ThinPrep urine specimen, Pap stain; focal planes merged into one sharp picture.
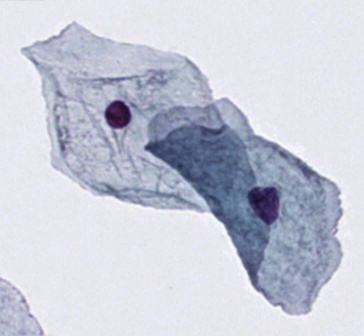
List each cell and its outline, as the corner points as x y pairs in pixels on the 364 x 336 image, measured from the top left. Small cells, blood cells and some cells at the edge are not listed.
Superficial squamous cell at [22 50 40 72 51 145 50 162 58 172 70 176 88 192 161 210 210 211 218 216 248 190 252 171 242 138 214 102 206 77 188 58 148 46 122 44 100 38 74 22 58 36 32 43]
Superficial squamous cell at [157 119 150 138 151 151 173 167 202 196 209 210 223 223 256 290 269 303 282 308 286 314 306 316 319 290 330 280 342 259 342 246 336 238 338 223 342 218 339 187 287 150 255 135 242 112 226 98 216 100 208 106 171 111]
In this view: 2 superficial squamous cells.